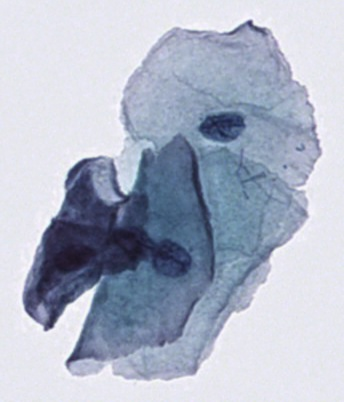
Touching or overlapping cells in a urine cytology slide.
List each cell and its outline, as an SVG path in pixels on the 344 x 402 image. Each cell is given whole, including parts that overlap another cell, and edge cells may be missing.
1. Superficial squamous epithelial cell: d="M252 21H246L228 33L170 30L153 46L141 66L132 73L126 83L120 105V123L132 139L155 146L143 159L140 170L148 161L155 160L170 166L193 182L210 243L215 252L222 255H246L253 251L266 222L291 205L292 195L307 181L314 163L320 159L322 153L308 89L293 79L290 63L282 54L272 31Z"
2. Superficial squamous epithelial cell: d="M109 157L84 159L70 170L66 179L64 203L40 239L34 265L26 279L22 304L24 311L45 329H52L65 308L90 291L104 274L126 266L131 258L130 240L120 230V213L126 199L118 184L114 161Z"
3. Superficial squamous epithelial cell: d="M308 211L296 204L294 194L263 167L245 163L226 153L218 155L210 170L215 185L212 195L208 191L205 171L189 142L174 139L151 150L140 165L138 179L120 210L118 222L102 242L100 259L104 278L96 288L90 313L74 352L66 363V369L78 377L96 375L106 365H111L116 375L137 381L176 379L194 374L213 350L220 330L229 316L249 306L255 290L268 277L270 253L306 222Z"
In this view: 3 superficial squamous cells.